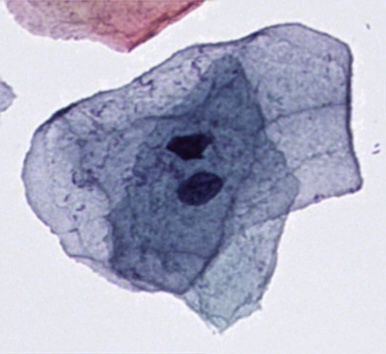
Papanicolaou-stained urine cytology from a healthy person.
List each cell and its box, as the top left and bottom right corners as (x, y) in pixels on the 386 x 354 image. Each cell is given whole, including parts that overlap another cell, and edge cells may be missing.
1. Superficial squamous epithelial cell: (24, 24), (366, 293)
2. Superficial squamous epithelial cell: (105, 54), (300, 333)
In this view: 2 superficial squamous cells.